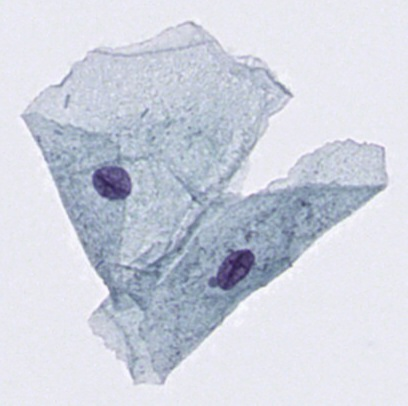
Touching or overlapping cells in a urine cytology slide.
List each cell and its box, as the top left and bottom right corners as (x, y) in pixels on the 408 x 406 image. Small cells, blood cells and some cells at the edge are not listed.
Superficial squamous cells: (22, 21), (292, 305); (88, 139), (390, 385)
2 superficial squamous cells.